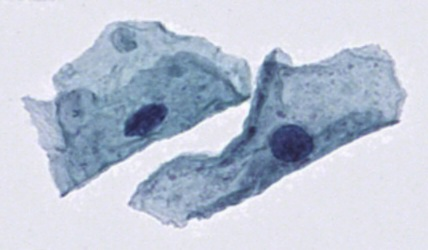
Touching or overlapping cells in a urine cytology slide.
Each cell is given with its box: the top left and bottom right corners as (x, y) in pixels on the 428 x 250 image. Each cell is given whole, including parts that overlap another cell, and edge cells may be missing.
Superficial squamous cells: (24, 21), (252, 195); (130, 45), (406, 227)
In this view: 2 superficial squamous cells.